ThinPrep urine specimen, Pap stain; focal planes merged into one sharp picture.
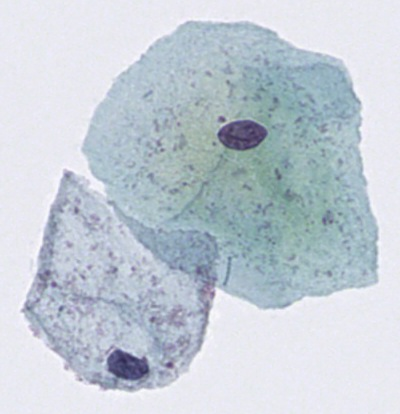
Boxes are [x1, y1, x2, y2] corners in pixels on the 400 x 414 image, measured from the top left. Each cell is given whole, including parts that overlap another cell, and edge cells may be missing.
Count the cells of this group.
Cells identified: 2 superficial squamous cells.
1. Superficial squamous epithelial cell: [82, 21, 378, 309]
2. Superficial squamous epithelial cell: [24, 171, 224, 393]